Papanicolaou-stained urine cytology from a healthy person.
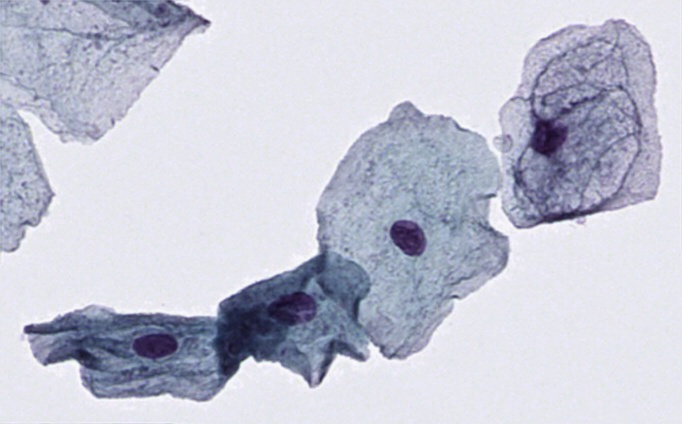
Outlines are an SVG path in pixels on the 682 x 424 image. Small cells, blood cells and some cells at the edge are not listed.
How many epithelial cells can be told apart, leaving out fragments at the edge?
4 superficial squamous cells.
Superficial squamous epithelial cell at d="M625 20L615 18L600 26H567L536 43L526 56L521 85L499 112L501 132L493 142V148L501 154V207L503 214L515 227L525 230L546 222L583 218L596 212H607L647 202L656 196L663 158L655 111L657 72L648 43L641 32Z"
Superficial squamous epithelial cell at d="M409 102H401L395 106L384 123L364 133L350 147L317 202L315 210L317 244L321 252L313 259V265L322 292L356 320L367 340L380 355L391 360H403L423 350L436 328L453 310L454 302L479 290L484 283L498 275L509 257L507 236L489 224L493 197L503 184V173L496 156L479 134L463 129L449 116L422 114Z"
Superficial squamous epithelial cell at d="M366 270L345 256L334 252H322L297 269L247 286L219 304V330L224 352L249 356L259 362H277L302 375L312 388H317L325 380L328 370L340 356L365 362L369 357V345L373 341V325L367 307L371 280Z"
Superficial squamous epithelial cell at d="M24 330L35 357L41 363H77L81 369V381L97 398L171 396L181 400L207 402L220 393L246 357L251 355L249 338L241 326L229 318L183 316L160 312L121 314L105 306H88L57 315L43 324L27 325Z"